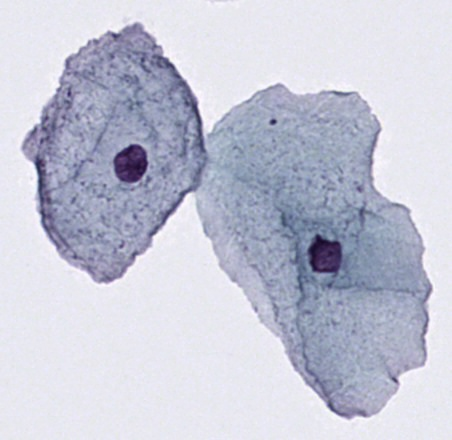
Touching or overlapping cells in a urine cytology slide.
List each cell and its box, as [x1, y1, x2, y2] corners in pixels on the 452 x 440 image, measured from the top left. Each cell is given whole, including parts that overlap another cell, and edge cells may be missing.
Superficial squamous cells: [22, 22, 208, 284]; [194, 84, 432, 418]
2 superficial squamous cells.